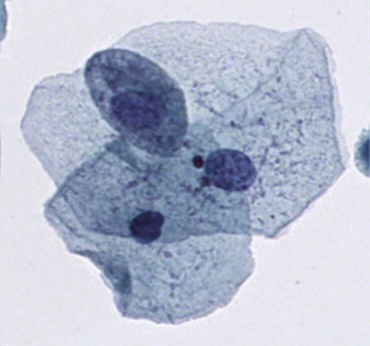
Papanicolaou-stained urine cytology from a healthy person.
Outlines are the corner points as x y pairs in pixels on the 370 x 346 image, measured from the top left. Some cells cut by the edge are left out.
- [90 51 86 59 85 80 95 111 115 134 137 152 162 163 179 159 177 157 190 125 187 99 179 83 134 48 116 44]: superficial squamous cell
- [28 97 20 119 26 142 44 170 62 190 83 227 90 232 162 245 193 246 227 243 246 238 277 238 283 229 308 213 339 182 350 163 350 148 337 109 332 46 324 34 303 28 290 33 234 27 200 19 150 21 136 27 107 47 85 71 64 71 47 78]: superficial squamous cell
- [211 120 177 120 154 124 114 139 101 148 74 176 56 186 42 208 44 219 56 234 60 247 93 264 105 276 124 311 139 322 170 328 191 326 211 316 241 293 256 275 258 257 254 247 247 186 224 137]: superficial squamous cell
3 superficial squamous cells.